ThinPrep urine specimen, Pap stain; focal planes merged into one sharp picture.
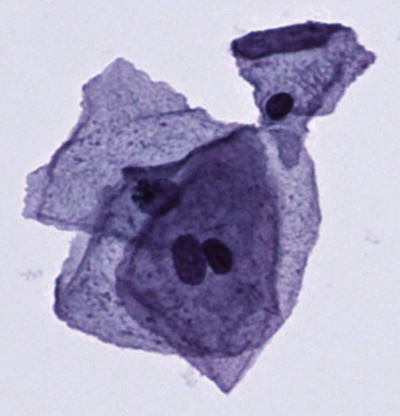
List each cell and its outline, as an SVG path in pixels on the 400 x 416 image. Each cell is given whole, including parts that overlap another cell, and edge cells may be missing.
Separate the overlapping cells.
3 superficial squamous cells.
Superficial squamous cell at d="M342 24L303 22L274 30L252 32L230 44V54L234 57L239 74L254 90V102L262 124L281 126L295 137L303 139L309 120L315 116L330 114L349 85L376 60L373 52L358 44L355 32Z"
Superficial squamous cell at d="M112 62L105 71L85 83L80 116L66 142L56 150L46 166L29 173L22 207L23 215L29 220L59 230L112 238L126 243L134 252H154L164 248L170 242L178 224L199 238L202 254L213 269L227 270L233 267L251 244L269 235L276 213V196L268 172L266 147L258 129L244 124L220 122L201 108H189L183 96L166 82L150 79L124 58Z"
Superficial squamous cell at d="M232 124L224 136L186 158L175 182L156 170H136L128 176L123 187L108 191L91 224L78 236L86 239L87 242L79 259L75 262L68 257L62 266L54 303L57 315L70 328L117 346H139L157 352L178 354L210 378L223 393L230 394L293 310L300 293L309 254L318 240L320 201L314 162L302 140L294 138L284 128Z"